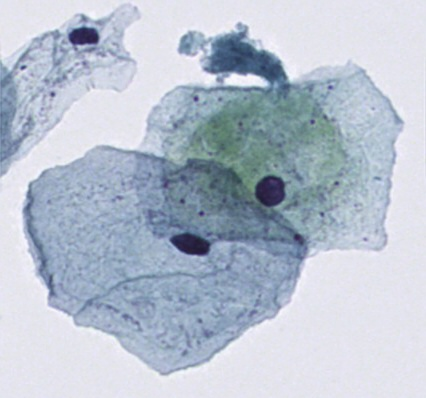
Papanicolaou-stained urine cytology from a healthy person.
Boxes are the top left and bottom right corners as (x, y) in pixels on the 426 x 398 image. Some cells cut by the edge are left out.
Superficial squamous cells: (135, 63), (403, 261); (23, 145), (309, 375)
Cells identified: 2 superficial squamous cells.